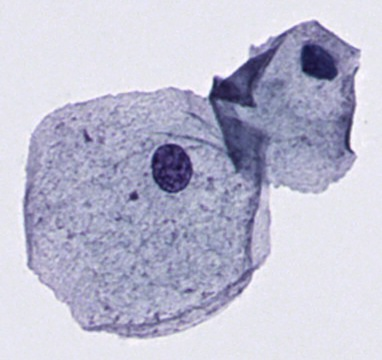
Urine cytology, liquid-based preparation, Papanicolaou stain.
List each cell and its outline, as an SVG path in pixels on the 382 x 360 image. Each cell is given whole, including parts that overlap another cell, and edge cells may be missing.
Superficial squamous cell at d="M306 20L252 49L246 64L230 78L215 79L209 104L215 112L225 148L243 174L253 180L291 188L296 192L321 194L331 183L340 179L357 160L350 148L349 136L357 105L353 81L361 56L355 47L329 32L317 20Z"
Superficial squamous cell at d="M231 107L181 88H165L155 92H124L65 105L46 115L35 128L29 142L23 205L27 241L26 261L37 278L69 306L74 320L86 331L109 332L122 338H160L185 331L230 305L248 286L253 273L269 258L271 208L269 176L265 166L267 136L262 130L243 120Z"
Cells identified: 2 superficial squamous cells.